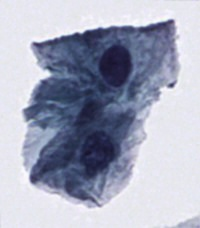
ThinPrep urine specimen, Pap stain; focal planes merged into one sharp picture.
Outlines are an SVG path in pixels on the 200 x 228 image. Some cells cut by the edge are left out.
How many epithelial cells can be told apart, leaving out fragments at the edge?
Cells identified: 3 superficial squamous cells.
- d="M180 74V58L176 44L178 28L172 20L139 27L97 28L31 44L32 54L38 64L83 97L95 116L129 122L142 120L162 90L173 86Z": superficial squamous epithelial cell
- d="M126 89L113 81L100 78L88 66L68 63L49 72L30 90L22 105V112L43 132L52 135H71L114 116L121 108Z": superficial squamous epithelial cell
- d="M88 94L82 99L73 117L54 130H48L40 119L29 121L24 143V162L31 183L38 189L58 194L70 202L88 208H101L124 190L132 180L138 150L146 138L142 121L120 108L104 104L96 95Z": superficial squamous epithelial cell